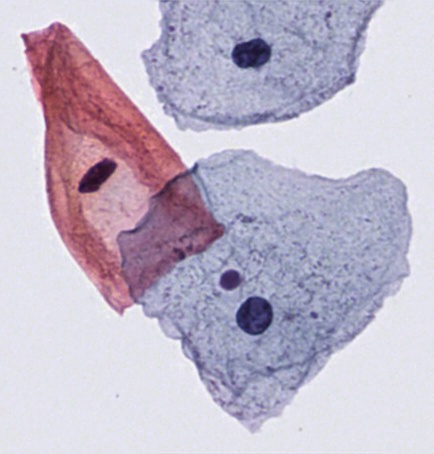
Urine cytology, liquid-based preparation, Papanicolaou stain.
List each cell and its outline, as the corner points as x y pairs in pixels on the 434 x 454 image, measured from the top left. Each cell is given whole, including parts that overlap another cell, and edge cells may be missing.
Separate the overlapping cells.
In this view: 2 superficial squamous cells.
Superficial squamous cell at [52 23 41 31 26 33 23 37 31 87 45 121 43 177 47 203 54 227 72 257 110 308 123 313 133 303 144 300 152 288 181 261 209 247 219 233 219 222 210 209 198 179 186 169 182 158 167 139 122 92 72 30 63 23]
Superficial squamous cell at [383 169 367 169 347 179 331 179 275 165 255 151 226 149 201 159 191 170 167 182 151 199 138 224 119 237 121 270 134 300 141 304 148 317 159 321 165 335 180 341 184 355 197 366 201 381 216 404 240 420 248 430 257 431 267 420 282 412 295 393 320 372 329 357 345 347 375 319 386 299 399 290 410 273 407 251 413 223 407 205 407 189 400 180]